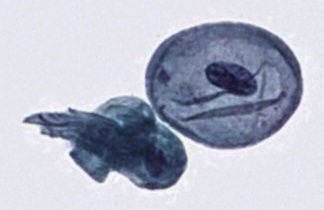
ThinPrep urine specimen, Pap stain; focal planes merged into one sharp picture.
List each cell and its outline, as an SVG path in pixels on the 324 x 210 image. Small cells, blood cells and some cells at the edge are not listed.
Superficial squamous cell at d="M178 32L159 46L148 63L146 93L159 118L180 134L215 149H243L274 134L295 112L304 90L302 71L298 59L281 38L250 23L233 21L207 23Z"
Superficial squamous cell at d="M133 98H110L85 118L76 134L69 158L80 171L99 183L105 184L112 172H119L136 164L151 150L157 134L155 115L146 105Z"
Superficial squamous cell at d="M106 139L103 155L132 186L139 189L171 190L169 188L178 184L188 169V151L179 136L168 127L134 121L119 128Z"
Cells identified: 3 superficial squamous cells.